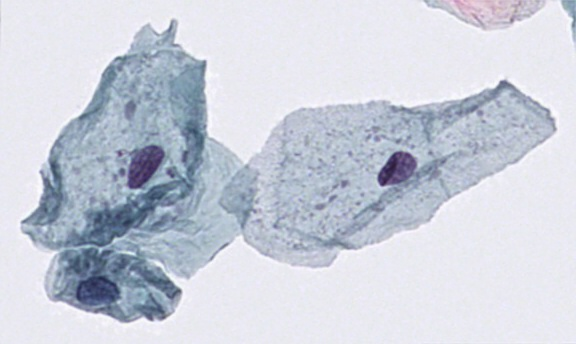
ThinPrep urine specimen, Pap stain; focal planes merged into one sharp picture.
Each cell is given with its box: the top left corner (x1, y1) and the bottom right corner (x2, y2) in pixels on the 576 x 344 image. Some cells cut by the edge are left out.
- x1=21, y1=22, x2=256, y2=278: superficial squamous cell
- x1=221, y1=82, x2=556, y2=268: superficial squamous cell
- x1=44, y1=245, x2=182, y2=322: superficial squamous cell
Cells identified: 3 superficial squamous cells.